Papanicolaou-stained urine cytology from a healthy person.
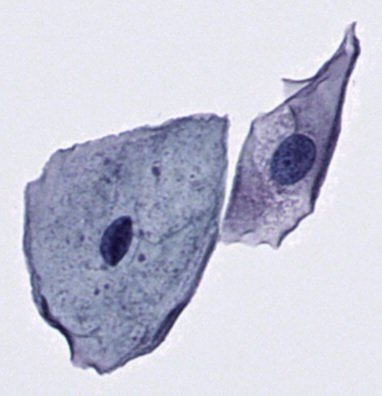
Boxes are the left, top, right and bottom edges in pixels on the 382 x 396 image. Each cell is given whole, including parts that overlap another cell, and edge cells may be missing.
- left=221, top=24, right=361, bottom=248: superficial squamous epithelial cell
- left=23, top=112, right=229, bottom=374: superficial squamous epithelial cell
Cells identified: 2 superficial squamous cells.